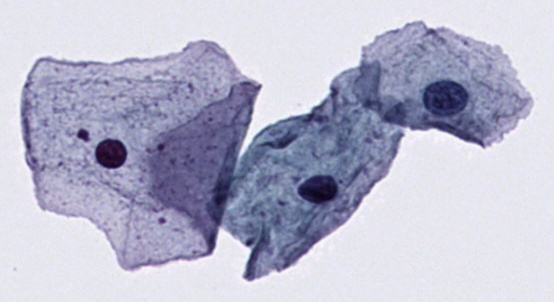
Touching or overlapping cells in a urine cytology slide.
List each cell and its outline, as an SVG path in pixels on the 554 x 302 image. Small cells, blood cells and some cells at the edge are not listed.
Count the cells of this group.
Cells identified: 3 superficial squamous cells.
- d="M363 48L359 66L352 71L353 93L362 106L393 126L415 131L436 129L480 147H492L514 130L533 107L530 94L519 82L509 58L499 47L463 37L449 28L433 29L427 27L423 21H412L401 29L385 32Z": superficial squamous epithelial cell
- d="M217 43L199 39L177 53L152 59H125L116 63L61 61L41 57L30 69L21 93V129L25 143V161L33 174L35 199L42 209L51 213L91 219L108 237L116 251L119 265L127 271H136L141 267H157L178 259H201L211 255L215 249L219 223L235 190L241 145L251 120L255 99L261 90L259 81L243 77L234 60Z": superficial squamous epithelial cell
- d="M373 65H361L343 71L335 77L326 98L312 112L281 119L259 132L237 161L233 173L215 189L209 202L210 213L225 231L251 251L243 272L247 280L257 281L273 271H283L300 260L317 241L343 225L368 192L390 171L401 144L405 112L397 101L382 93L381 75Z": superficial squamous epithelial cell